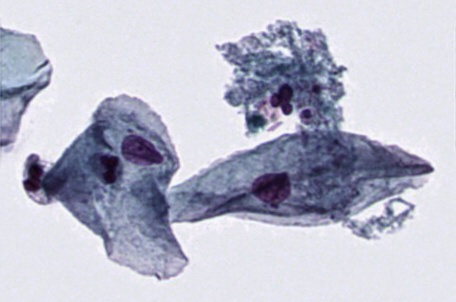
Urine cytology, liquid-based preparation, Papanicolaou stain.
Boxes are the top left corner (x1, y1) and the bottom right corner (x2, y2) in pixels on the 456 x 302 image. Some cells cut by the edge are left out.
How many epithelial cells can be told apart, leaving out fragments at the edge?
In this view: 3 superficial squamous cells.
1. Superficial squamous cell: x1=0, y1=29, x2=52, y2=149
2. Superficial squamous cell: x1=162, y1=131, x2=434, y2=227
3. Superficial squamous cell: x1=46, y1=95, x2=188, y2=279